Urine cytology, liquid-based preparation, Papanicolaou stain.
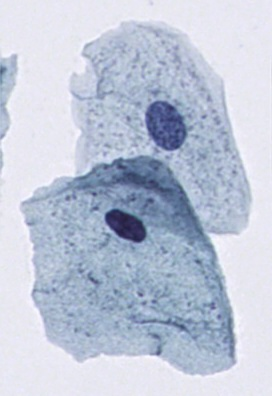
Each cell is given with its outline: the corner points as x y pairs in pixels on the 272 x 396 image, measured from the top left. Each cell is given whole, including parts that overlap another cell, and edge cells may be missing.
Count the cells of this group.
Cells identified: 2 superficial squamous cells.
1. Superficial squamous cell: [88 43 82 52 86 59 86 70 73 75 69 84 74 122 82 132 74 155 74 166 80 174 80 180 88 187 103 193 115 212 182 238 195 238 205 233 238 234 248 226 252 194 236 150 226 110 224 85 192 42 180 30 166 24 132 20]
2. Superficial squamous cell: [22 202 20 211 30 230 34 246 36 276 32 299 42 315 50 342 80 362 98 354 158 356 174 368 195 376 209 376 228 370 236 364 234 314 228 302 226 282 210 238 198 222 182 186 167 165 152 156 137 156 110 164 100 164 83 176 58 178 47 186 38 188]